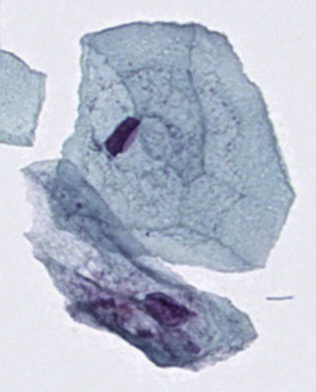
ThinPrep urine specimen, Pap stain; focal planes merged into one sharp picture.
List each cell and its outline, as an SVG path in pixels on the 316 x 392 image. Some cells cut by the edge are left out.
1. Superficial squamous epithelial cell: d="M82 36V78L78 91L80 110L76 127L63 144L62 158L58 162L56 187L50 204L54 222L98 250L118 254L140 264L159 260L176 266H202L224 274L250 272L263 267L280 237L296 192L288 176L286 162L262 92L245 75L229 40L222 32L208 30L197 22L177 24L163 20L131 22Z"
2. Superficial squamous epithelial cell: d="M23 170L26 194L36 210L34 224L26 237L32 245L33 253L46 266L55 286L64 294L66 312L76 322L90 325L97 330L112 332L142 351L157 366L186 368L193 372L229 359L256 340V328L246 314L224 296L202 292L171 271L126 228L79 167L68 160H42L28 165Z"
2 superficial squamous cells.